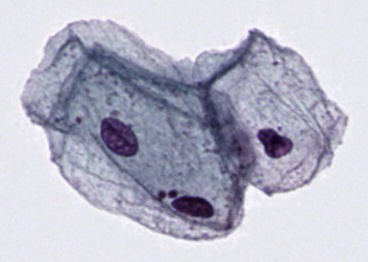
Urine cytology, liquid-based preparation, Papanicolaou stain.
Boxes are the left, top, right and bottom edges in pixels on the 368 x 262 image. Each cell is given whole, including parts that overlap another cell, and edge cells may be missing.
- left=194, top=29, right=348, bottom=195: superficial squamous cell
- left=37, top=21, right=258, bottom=241: superficial squamous cell
2 superficial squamous cells.